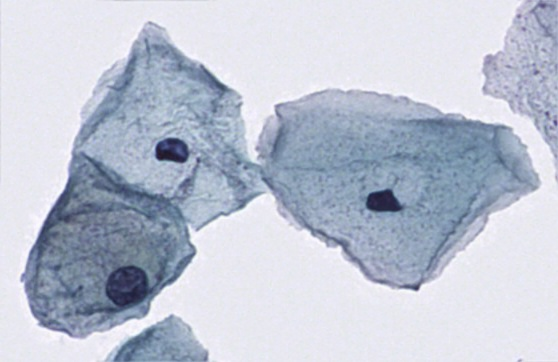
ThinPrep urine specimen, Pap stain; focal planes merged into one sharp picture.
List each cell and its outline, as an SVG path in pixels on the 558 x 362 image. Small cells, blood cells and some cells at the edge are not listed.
Superficial squamous epithelial cell at d="M149 23L141 29L126 59L104 74L94 96L83 107L81 127L74 141L69 169L153 219L201 229L223 215L241 210L251 199L265 192L266 177L261 167L249 157L241 115L243 100L240 95L223 85L206 66L184 56L171 43L165 29L156 23Z"
Superficial squamous epithelial cell at d="M255 147L262 179L274 195L281 217L299 229H306L321 243L341 249L345 259L354 264L368 280L410 291L437 278L448 262L479 235L493 212L506 208L535 190L541 182L531 167L527 149L507 125L472 121L459 113L444 115L431 106L405 97H392L371 91L325 89L296 101L279 103L275 113L265 119Z"
Superficial squamous epithelial cell at d="M75 157L69 166V183L47 215L39 238L29 253L23 283L29 307L44 328L83 339L94 332L112 329L129 319L145 316L155 295L183 273L195 255V245L191 242L181 213L169 200L125 183L91 160Z"
3 superficial squamous cells.